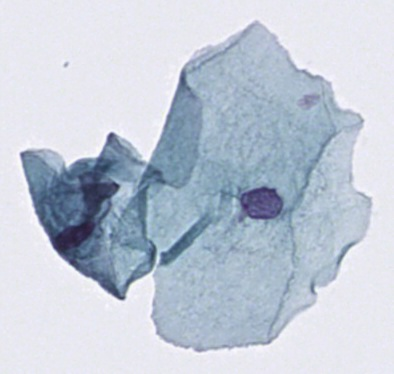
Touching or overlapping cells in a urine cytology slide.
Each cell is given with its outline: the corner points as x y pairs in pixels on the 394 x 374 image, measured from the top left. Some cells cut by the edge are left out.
- [260 22 251 23 241 33 219 45 210 45 199 50 186 63 159 142 139 181 122 227 126 233 141 235 157 258 155 298 151 313 153 323 163 341 182 349 216 351 271 342 295 315 315 305 318 289 337 277 341 260 351 247 363 239 371 217 371 200 365 193 357 190 351 181 353 146 362 129 363 117 355 111 341 109 335 101 331 85 324 78 299 71 280 42]: superficial squamous cell
- [25 149 21 154 21 164 25 170 37 219 49 236 51 245 79 273 91 277 104 290 123 301 131 284 149 275 159 257 147 228 147 202 150 191 159 180 156 173 146 165 132 144 115 133 107 138 100 156 95 159 79 159 67 165 61 156 51 149]: superficial squamous cell
2 superficial squamous cells.